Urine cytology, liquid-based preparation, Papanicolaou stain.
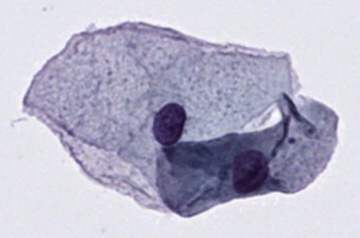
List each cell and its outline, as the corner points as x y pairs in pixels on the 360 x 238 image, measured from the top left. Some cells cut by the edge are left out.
Superficial squamous cell at [75 35 58 55 36 73 22 105 28 114 43 122 57 135 84 174 104 187 128 195 148 209 170 209 189 217 208 206 211 185 237 158 252 151 272 153 278 146 280 135 272 125 262 129 253 127 274 111 285 116 300 88 300 81 288 54 235 43 216 45 188 37 175 29 128 21 108 29 90 29]
Superficial squamous cell at [338 116 316 99 286 93 276 103 280 119 268 127 224 133 213 139 184 139 162 151 156 169 160 197 172 212 184 217 193 217 218 203 242 197 266 195 276 191 296 193 313 182 328 165 338 141]
2 superficial squamous cells.